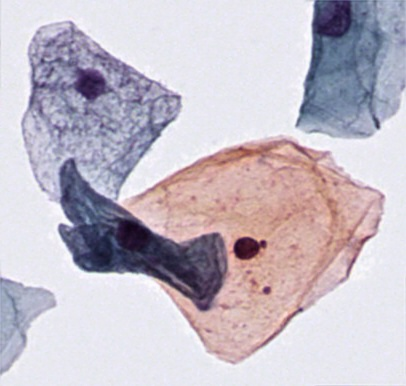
Urine cytology, liquid-based preparation, Papanicolaou stain.
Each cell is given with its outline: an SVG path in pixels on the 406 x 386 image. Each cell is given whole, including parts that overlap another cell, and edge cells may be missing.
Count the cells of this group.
3 superficial squamous cells.
- d="M59 21L39 27L31 39V96L27 111L21 119V131L37 185L50 199L65 207L69 219L78 221V216L70 211V207L99 199L111 201L120 192L139 159L147 153L168 124L176 119L181 111V99L165 86L147 79L143 73L108 54L70 21Z": superficial squamous epithelial cell
- d="M72 174L71 187L61 202L71 223H61L57 230L80 268L89 273H145L160 281H171L184 287L205 307L213 303L227 272V247L219 236L199 235L185 241L166 239L115 201H109L93 192L77 174Z": superficial squamous epithelial cell
- d="M289 135H274L225 147L175 171L129 200L125 206L137 224L138 241L148 256L163 269V283L175 305L199 335L203 347L213 357L230 365L243 362L264 348L283 331L291 319L316 304L323 295L344 284L363 246L379 231L385 206L383 193L348 176L329 151L311 149Z": superficial squamous epithelial cell